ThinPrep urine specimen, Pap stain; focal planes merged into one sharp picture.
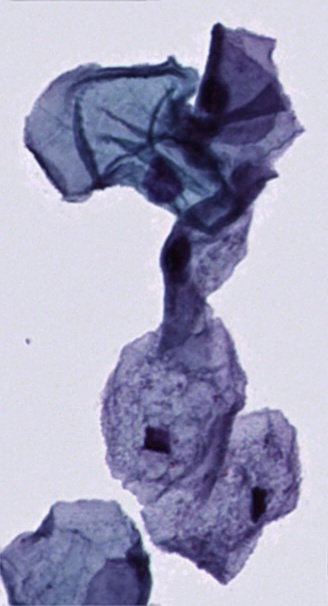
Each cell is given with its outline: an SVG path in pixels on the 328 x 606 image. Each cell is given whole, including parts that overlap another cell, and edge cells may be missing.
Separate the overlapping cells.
6 superficial squamous cells.
Superficial squamous cell at d="M218 25L202 86L185 126V141L191 154L199 160V173L222 190L243 195L275 167L289 146L303 134V129L280 88L277 68L272 61L275 41L267 40L256 32L231 31Z"
Superficial squamous cell at d="M266 150L259 145L220 142L214 139V119L211 116L195 114L187 105L189 96L199 84L197 70L180 64L176 57L161 64L107 66L92 61L71 67L62 72L26 112L23 129L29 155L64 201L83 202L98 190L110 186H128L143 193L152 204L202 230H212L222 225L259 192L263 170L268 165Z"
Superficial squamous cell at d="M270 169L253 167L246 161L238 162L229 172L221 189L185 213L169 236L161 253L166 313L159 357L167 356L189 336L207 300L244 260L253 225L252 206L277 175Z"
Superficial squamous cell at d="M204 301L188 311L166 315L158 332L148 333L128 343L121 351L118 364L108 377L101 394L100 430L106 445L108 470L146 507L171 491L203 487L216 479L226 460L232 425L246 405L248 380L238 361L231 335Z"
Superficial squamous cell at d="M274 409L218 414L194 437L174 441L162 471L144 481L138 490V497L142 501V523L153 544L166 553H176L190 559L224 585L230 583L259 541L265 525L288 515L299 499L302 463L297 433L281 412Z"
Superficial squamous cell at d="M136 523L119 504L107 499L54 503L48 517L36 530L21 534L2 551L0 571L5 601L16 605L149 604L152 595L150 559Z"